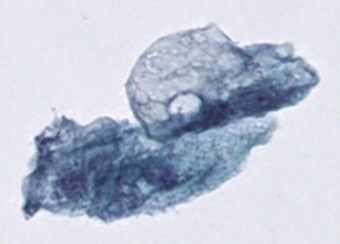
ThinPrep urine specimen, Pap stain; focal planes merged into one sharp picture.
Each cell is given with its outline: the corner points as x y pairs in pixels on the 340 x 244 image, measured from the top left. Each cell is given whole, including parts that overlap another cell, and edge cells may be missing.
1. Superficial squamous epithelial cell: [320 76 306 60 298 58 288 44 253 44 240 48 218 26 208 24 168 34 150 45 132 68 132 74 126 82 126 94 132 112 148 136 158 143 167 144 182 134 221 127 244 118 262 118 282 108 296 105 318 84]
2. Superficial squamous epithelial cell: [60 118 44 132 40 132 36 138 38 152 32 160 30 174 22 180 22 216 30 220 42 212 70 218 86 215 100 218 120 188 122 164 126 155 125 140 136 127 132 123 112 118 99 118 89 126 78 126 67 118]
3. Superficial squamous epithelial cell: [278 124 272 118 229 118 210 124 179 117 164 118 148 126 125 124 118 130 112 146 97 153 92 159 92 182 86 212 101 222 117 222 138 214 158 215 180 204 186 204 240 173 253 147 268 141]
3 superficial squamous cells.